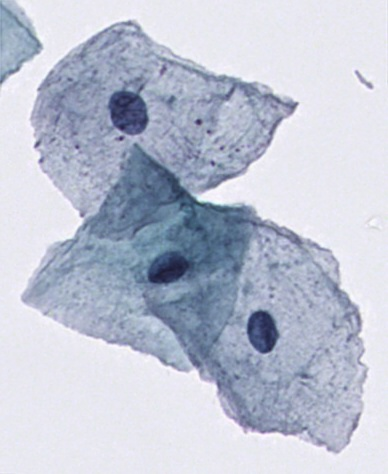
Papanicolaou-stained urine cytology from a healthy person.
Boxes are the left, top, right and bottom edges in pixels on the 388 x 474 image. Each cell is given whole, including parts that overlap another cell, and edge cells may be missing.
Superficial squamous cells: left=30, top=20, right=300, bottom=243; left=22, top=143, right=259, bottom=374; left=132, top=203, right=369, bottom=453
Cells identified: 3 superficial squamous cells.